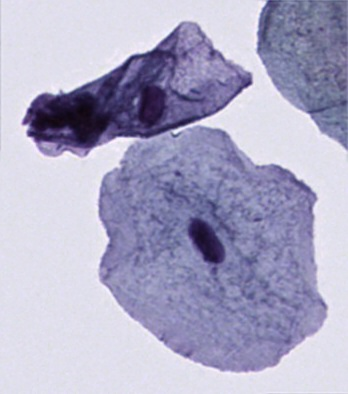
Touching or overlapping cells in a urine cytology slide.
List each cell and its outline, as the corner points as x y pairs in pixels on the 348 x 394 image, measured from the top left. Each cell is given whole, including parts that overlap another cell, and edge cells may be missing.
1. Superficial squamous cell: [252 76 218 52 196 22 182 21 152 51 130 55 118 68 75 92 66 95 38 95 22 119 22 129 48 157 67 151 77 157 84 157 97 145 114 137 156 137 216 114 250 85]
2. Superficial squamous cell: [134 141 121 164 104 175 100 186 98 216 110 239 99 265 99 279 128 315 143 324 165 346 184 358 207 367 240 373 275 366 298 343 319 330 328 313 328 306 318 293 314 257 316 193 280 165 254 165 234 145 226 132 216 127 195 125 177 133 163 133]
In this view: 2 superficial squamous cells.